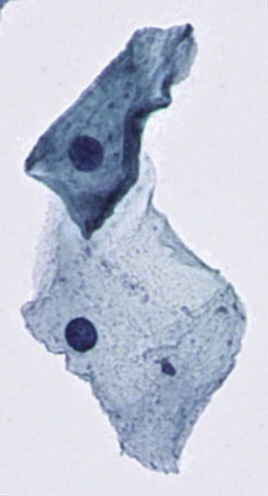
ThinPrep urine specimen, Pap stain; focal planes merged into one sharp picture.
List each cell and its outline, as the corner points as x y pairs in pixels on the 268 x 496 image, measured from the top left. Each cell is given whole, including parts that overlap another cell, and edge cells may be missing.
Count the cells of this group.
Cells identified: 2 superficial squamous cells.
1. Superficial squamous epithelial cell: [189 24 174 28 138 30 126 48 83 91 79 99 56 118 26 158 24 172 63 199 69 215 86 235 91 236 105 223 118 201 137 180 142 166 140 152 144 126 155 111 169 105 168 89 183 81 192 68 198 44 194 38 194 28]
2. Superficial squamous epithelial cell: [145 161 140 164 137 175 128 187 81 192 66 199 64 204 55 202 48 208 32 268 34 295 32 300 23 306 22 316 24 324 36 340 50 352 62 355 65 366 71 373 90 382 97 400 118 434 122 452 138 460 148 470 161 474 176 474 182 450 198 417 206 408 210 396 234 369 236 357 242 348 248 318 243 302 230 282 219 271 193 255 176 236 163 214 151 204 156 171 151 163]